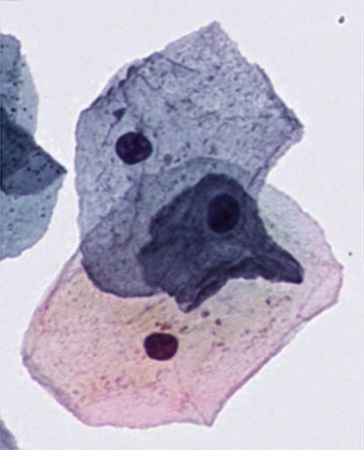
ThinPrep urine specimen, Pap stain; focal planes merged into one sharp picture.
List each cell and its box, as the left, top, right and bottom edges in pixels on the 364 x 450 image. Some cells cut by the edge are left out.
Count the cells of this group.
In this view: 3 superficial squamous cells.
1. Superficial squamous cell: left=74, top=23, right=304, bottom=309
2. Superficial squamous cell: left=140, top=170, right=306, bottom=308
3. Superficial squamous cell: left=22, top=168, right=344, bottom=429